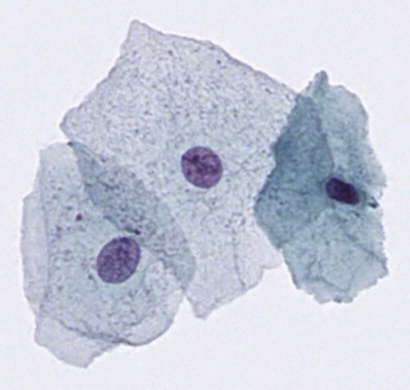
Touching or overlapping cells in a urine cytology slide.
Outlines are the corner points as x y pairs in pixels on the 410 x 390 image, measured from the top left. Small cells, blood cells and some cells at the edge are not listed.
- [134 21 121 46 117 63 88 98 66 114 61 122 61 133 67 137 77 171 95 207 105 213 120 231 151 251 174 272 182 283 191 311 198 318 205 319 215 309 256 286 268 270 280 263 285 247 319 217 329 198 327 183 333 170 333 155 319 109 310 96 305 93 299 94 283 82 232 58 211 41 161 33 141 21]: superficial squamous epithelial cell
- [319 73 298 98 273 147 273 171 257 195 253 205 253 217 257 227 282 253 297 288 321 303 349 303 360 292 385 277 388 272 381 195 387 181 369 141 369 119 362 103 349 89 332 85 325 73]: superficial squamous epithelial cell
- [58 143 41 151 34 189 23 201 23 287 25 297 35 311 36 341 61 361 75 367 87 367 97 356 113 347 147 345 164 334 177 315 197 263 184 233 165 201 129 167 101 158 81 145]: superficial squamous epithelial cell
In this view: 3 superficial squamous cells.